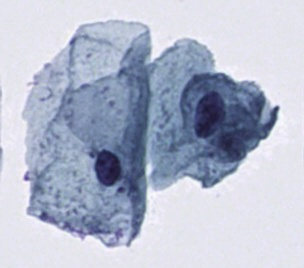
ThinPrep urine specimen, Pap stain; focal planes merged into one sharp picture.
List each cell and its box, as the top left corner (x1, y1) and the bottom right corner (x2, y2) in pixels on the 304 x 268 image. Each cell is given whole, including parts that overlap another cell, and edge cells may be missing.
- x1=180, y1=72, x2=268, y2=161: superficial squamous epithelial cell
- x1=59, y1=37, x2=282, y2=193: superficial squamous epithelial cell
- x1=22, y1=20, x2=152, y2=248: superficial squamous epithelial cell
3 superficial squamous cells.